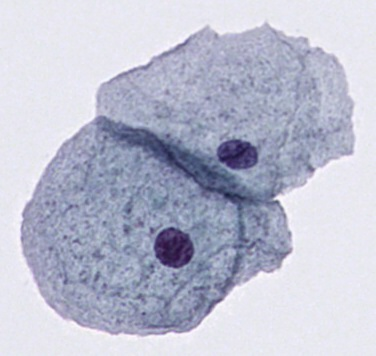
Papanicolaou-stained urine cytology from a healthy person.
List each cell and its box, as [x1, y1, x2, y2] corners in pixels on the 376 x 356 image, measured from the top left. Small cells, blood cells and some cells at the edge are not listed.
- [96, 24, 356, 204]: superficial squamous cell
- [22, 116, 292, 336]: superficial squamous cell
In this view: 2 superficial squamous cells.